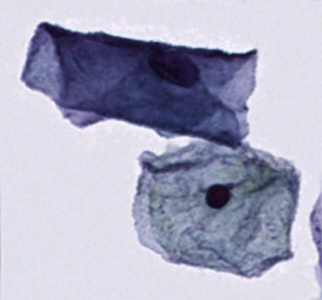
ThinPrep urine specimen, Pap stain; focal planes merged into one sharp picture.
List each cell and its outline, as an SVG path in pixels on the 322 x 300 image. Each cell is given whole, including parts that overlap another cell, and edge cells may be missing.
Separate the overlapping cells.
In this view: 2 superficial squamous cells.
Superficial squamous cell at d="M31 38L21 79L25 85L48 95L59 106L61 114L77 128H87L103 120H121L153 129L166 138L195 136L215 146H237L249 133L247 102L255 88L257 53L254 50L227 52L185 48L160 42L120 38L103 32H75L47 22L40 23Z"
Superficial squamous cell at d="M141 152V174L131 210L135 230L143 246L161 254L171 264H187L229 272L244 278H259L275 264L293 256L291 227L299 207L301 176L289 160L252 148L243 140L228 144L211 140H191L157 156L151 152Z"